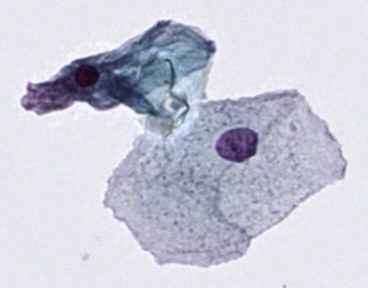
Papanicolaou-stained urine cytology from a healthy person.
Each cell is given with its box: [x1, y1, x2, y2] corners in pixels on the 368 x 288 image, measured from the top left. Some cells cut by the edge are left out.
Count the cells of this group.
In this view: 2 superficial squamous cells.
1. Superficial squamous epithelial cell: [20, 20, 216, 136]
2. Superficial squamous epithelial cell: [104, 90, 347, 268]